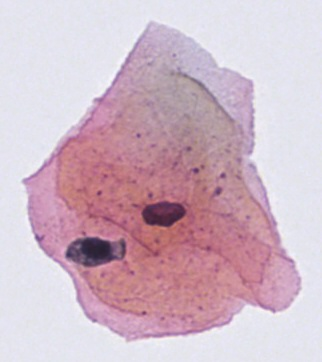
ThinPrep urine specimen, Pap stain; focal planes merged into one sharp picture.
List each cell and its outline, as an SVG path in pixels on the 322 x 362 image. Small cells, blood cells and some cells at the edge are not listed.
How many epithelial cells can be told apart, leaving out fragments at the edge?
In this view: 2 superficial squamous cells.
1. Superficial squamous epithelial cell: d="M155 21L145 27L143 35L124 60L106 92L90 104L80 121L62 136L46 162L33 175L23 180V187L27 191V217L38 245L47 257L61 263L71 277L79 305L85 315L128 341L203 333L226 325L245 305H255L275 313L283 312L293 305L301 289V276L297 265L281 243L277 225L269 209L267 191L251 160L255 147L252 82L231 69L220 67L203 47L183 33Z"
2. Superficial squamous epithelial cell: d="M155 66L143 76L133 95L118 110L66 139L60 151L55 192L82 215L77 239L78 256L88 285L100 297L122 309L186 312L208 317L221 311L228 302L250 288L260 276L263 286L274 262L276 233L271 216L247 182L240 143L226 106L189 73L169 66Z"